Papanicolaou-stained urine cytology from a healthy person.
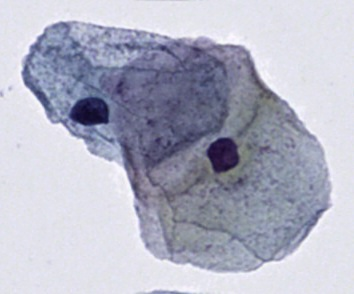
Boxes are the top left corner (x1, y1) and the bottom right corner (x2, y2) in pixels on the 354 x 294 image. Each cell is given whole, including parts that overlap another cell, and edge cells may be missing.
- x1=21, y1=21, x2=231, y2=169: superficial squamous epithelial cell
- x1=111, y1=37, x2=331, y2=273: superficial squamous epithelial cell
In this view: 2 superficial squamous cells.